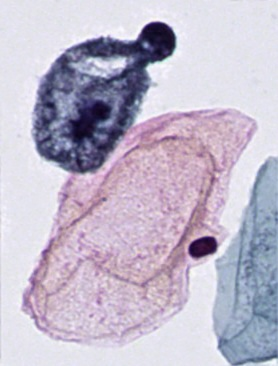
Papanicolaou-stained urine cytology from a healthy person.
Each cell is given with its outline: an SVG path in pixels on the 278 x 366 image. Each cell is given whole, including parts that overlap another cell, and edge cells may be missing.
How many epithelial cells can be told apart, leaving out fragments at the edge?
2 superficial squamous cells.
- d="M173 31L163 23L153 22L144 27L136 43L113 37H95L67 49L41 77L37 87V100L31 118V135L37 153L50 163L71 173H94L102 168L122 145L140 117L143 101L151 85L146 70L147 64L164 59L175 46Z": superficial squamous cell
- d="M257 123L233 109L164 113L129 127L113 157L101 166L88 171H75L68 176L57 195V213L51 225L49 239L40 253L21 301L24 313L33 319L41 333L49 339L88 347H123L151 333L179 312L189 298V267L215 257L227 239V230L219 220L229 201L231 171L243 149L252 141Z": superficial squamous cell